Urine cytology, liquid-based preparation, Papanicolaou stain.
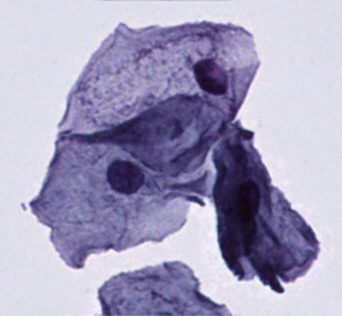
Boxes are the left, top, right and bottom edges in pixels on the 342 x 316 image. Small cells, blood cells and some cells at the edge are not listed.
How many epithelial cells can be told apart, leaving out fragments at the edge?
Cells identified: 3 superficial squamous cells.
Superficial squamous cell at left=61, top=22, right=259, bottom=174
Superficial squamous cell at left=31, top=98, right=221, bottom=270
Superficial squamous cell at left=211, top=122, right=321, bottom=292